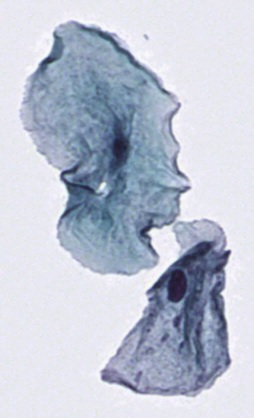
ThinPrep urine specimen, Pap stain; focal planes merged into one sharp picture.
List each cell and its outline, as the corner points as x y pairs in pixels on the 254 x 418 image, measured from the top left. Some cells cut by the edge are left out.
Superficial squamous epithelial cell at [67 21 53 31 53 47 25 83 25 95 19 112 21 122 39 153 58 170 63 185 71 195 71 201 57 226 60 243 76 260 96 273 132 275 142 269 151 269 159 263 151 235 177 221 179 198 191 187 189 177 177 164 181 147 171 129 171 123 181 103 162 85 152 70 134 58 121 37 94 25]
Superficial squamous epithelial cell at [218 224 201 219 181 221 173 230 176 237 187 239 191 243 186 246 184 254 168 266 163 275 147 289 147 305 143 316 127 333 112 359 102 369 101 379 105 383 127 387 139 395 195 397 212 386 230 367 229 333 223 302 225 267 229 251 225 231]
2 superficial squamous cells.